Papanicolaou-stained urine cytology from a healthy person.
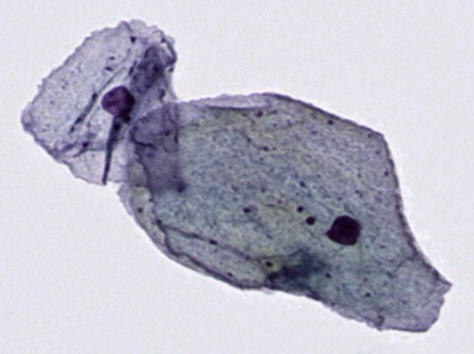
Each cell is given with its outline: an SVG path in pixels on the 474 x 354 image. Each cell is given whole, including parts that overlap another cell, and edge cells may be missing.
- d="M138 19L123 21L92 32L63 65L45 77L36 97L21 113V125L57 163L65 165L76 178L87 183H146L151 178L150 161L155 158L169 160L173 155L179 131V105L173 92V71L177 62L174 41L153 25H147Z": superficial squamous epithelial cell
- d="M132 125L127 139L128 159L122 183L117 191L119 199L158 249L175 263L221 280L235 289L284 291L315 299L335 313L378 331L423 333L439 319L441 305L451 284L431 265L414 239L405 217L393 157L384 137L375 130L327 113L305 101L278 93L219 95L187 103L173 101L136 120Z": superficial squamous epithelial cell
2 superficial squamous cells.